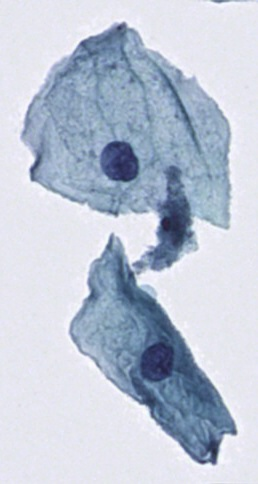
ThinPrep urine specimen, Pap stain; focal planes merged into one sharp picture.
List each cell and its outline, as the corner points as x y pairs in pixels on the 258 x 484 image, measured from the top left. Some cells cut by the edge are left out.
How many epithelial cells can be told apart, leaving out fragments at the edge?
Cells identified: 2 superficial squamous cells.
Superficial squamous cell at [49 70 47 79 30 104 21 132 24 144 35 158 29 168 31 180 67 200 81 202 110 216 157 212 163 222 186 232 192 228 195 218 220 228 230 226 231 130 216 103 206 95 197 81 178 71 159 53 146 48 141 36 125 24 117 24 83 40 71 56 59 60]
Superficial squamous cell at [113 235 100 256 92 262 87 278 89 293 69 326 71 340 129 398 147 406 155 422 174 437 193 460 200 464 215 464 222 437 237 431 235 421 211 380 197 366 183 334 176 329 158 302 155 292 135 282 127 264 125 246 118 236]